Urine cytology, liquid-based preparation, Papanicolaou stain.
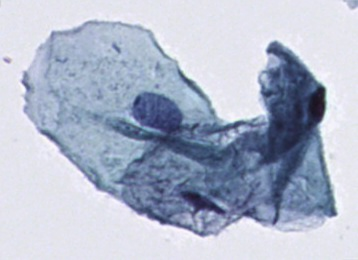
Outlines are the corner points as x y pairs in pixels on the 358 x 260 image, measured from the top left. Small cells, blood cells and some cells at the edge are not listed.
1. Superficial squamous cell: [20 84 19 96 29 124 78 176 109 195 124 194 161 177 198 166 230 147 229 131 214 107 185 75 179 62 162 51 153 32 141 27 91 20 77 30 49 32 30 61]
2. Superficial squamous cell: [282 41 269 42 257 80 263 111 264 150 267 159 272 163 281 161 323 124 328 107 328 97 323 85 316 80 303 59]
3. Superficial squamous cell: [209 125 205 130 202 159 206 182 220 205 254 224 296 235 317 230 336 212 338 214 328 153 316 117 299 109 283 109 251 116 226 117]
4. Superficial squamous cell: [186 121 176 125 126 168 119 182 119 193 126 207 138 215 194 235 211 236 231 223 238 223 246 213 255 209 264 199 266 183 247 154 239 124 222 122 205 126]
In this view: 4 superficial squamous cells.